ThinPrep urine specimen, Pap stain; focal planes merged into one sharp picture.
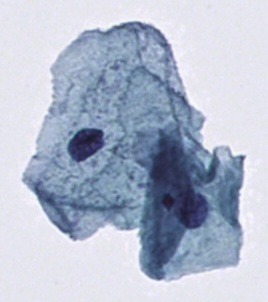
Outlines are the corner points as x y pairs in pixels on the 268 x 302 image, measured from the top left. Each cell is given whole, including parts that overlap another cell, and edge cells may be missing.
1. Superficial squamous epithelial cell: [146 23 132 21 104 31 87 30 63 50 52 67 52 103 36 141 36 153 22 179 34 191 50 221 75 241 88 238 106 225 132 231 160 219 175 209 190 185 186 137 199 134 204 124 204 115 186 99 184 85 166 37 157 28]
2. Superficial squamous epithelial cell: [178 129 160 137 148 158 150 183 140 222 140 269 156 281 175 281 184 275 236 267 240 262 240 251 244 245 244 233 240 224 244 157 226 145 206 151 199 142 185 136]
2 superficial squamous cells.